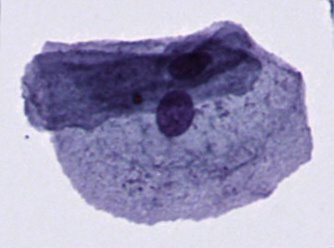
Urine cytology, liquid-based preparation, Papanicolaou stain.
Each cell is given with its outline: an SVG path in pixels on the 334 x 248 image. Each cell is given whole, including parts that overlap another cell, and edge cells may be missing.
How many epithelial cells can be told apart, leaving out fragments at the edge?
Cells identified: 2 superficial squamous cells.
- d="M263 66L257 56L211 37L178 40L157 54L112 52L93 48L51 49L33 54L25 65L21 78L24 117L40 131L66 127L94 131L106 118L119 114L156 113L170 106L195 105L219 96L248 94L254 90V83L262 73Z": superficial squamous cell
- d="M305 80L292 64L268 53L248 31L227 21L191 35L166 40L45 43L36 59L47 98L42 120L51 127L52 147L64 174L76 193L90 206L138 224L219 219L257 200L272 196L294 171L312 161L314 149L307 118Z": superficial squamous cell